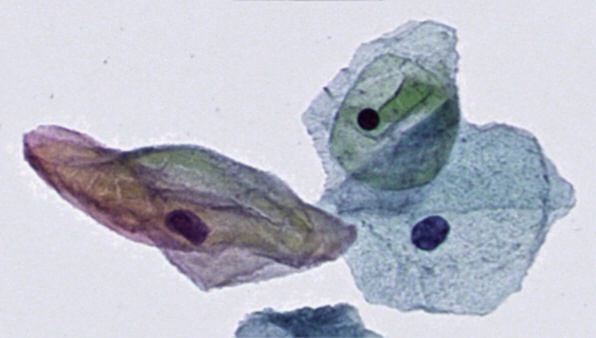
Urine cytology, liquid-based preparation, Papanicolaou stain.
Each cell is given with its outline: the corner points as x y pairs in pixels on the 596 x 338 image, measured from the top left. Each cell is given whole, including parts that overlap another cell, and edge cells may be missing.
- [453 28 434 21 408 21 388 35 364 43 356 49 349 67 337 74 306 109 302 122 324 165 326 188 353 179 375 191 408 191 430 183 442 171 452 155 462 125 456 87 458 52]: superficial squamous epithelial cell
- [22 138 22 154 29 165 68 202 100 225 137 243 158 248 175 268 205 291 284 277 334 261 352 245 356 235 354 226 328 211 308 205 272 173 243 165 206 147 156 145 135 151 114 151 82 133 54 125 33 129]: superficial squamous epithelial cell
- [448 105 380 147 355 173 327 188 322 206 326 211 334 213 340 221 346 261 357 288 368 303 400 311 483 317 520 290 548 231 554 222 570 213 576 201 573 186 559 175 530 131 504 123 474 125 462 120 457 105]: superficial squamous epithelial cell
In this view: 3 superficial squamous cells.